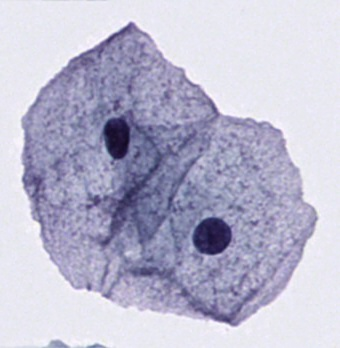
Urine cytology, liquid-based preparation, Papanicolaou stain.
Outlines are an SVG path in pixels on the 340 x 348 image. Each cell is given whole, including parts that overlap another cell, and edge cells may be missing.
Superficial squamous cell at d="M134 24L124 26L70 61L42 88L22 118V186L28 194L30 214L39 223L42 244L62 276L73 287L82 290H100L116 270L121 257L139 247L159 228L170 210L172 196L188 169L206 150L212 126L218 118L216 106L210 96L201 87L192 84L182 69L167 61L151 37Z"
Superficial squamous cell at d="M270 122L216 114L208 120L179 126L166 135L160 142L158 156L148 172L131 176L123 184L110 213L104 245V266L96 290L120 306H132L162 314H178L199 320H214L230 326L242 324L255 311L276 299L290 282L318 220L315 209L302 200L300 172L287 152L283 134Z"
2 superficial squamous cells.